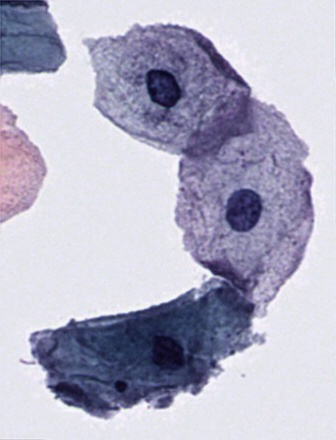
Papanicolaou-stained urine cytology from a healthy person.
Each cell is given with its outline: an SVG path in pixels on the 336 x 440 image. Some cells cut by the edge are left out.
1. Superficial squamous epithelial cell: d="M86 39L96 73L94 105L108 120L132 138L152 148L177 154L184 160L208 164L228 144L253 126L254 112L249 85L200 32L186 26L152 24L133 26L121 38L100 36Z"
2. Superficial squamous epithelial cell: d="M249 95L226 101L187 142L178 164V196L174 220L184 235L182 244L189 255L200 266L214 272L219 279L234 288L247 301L251 316L260 318L266 314L269 303L282 284L298 270L313 232L314 207L310 195L312 175L304 166L308 147L293 132L281 112Z"
3. Superficial squamous epithelial cell: d="M246 298L231 283L214 280L206 292H188L166 304L124 314H106L86 320H74L56 330H39L31 335L30 346L37 362L48 372V390L70 405L80 406L82 394L97 392L105 396L117 410L132 408L140 402H146L157 410H165L181 394H200L210 379L222 372L220 362L222 359L251 344L254 335Z"
Cells identified: 3 superficial squamous cells.